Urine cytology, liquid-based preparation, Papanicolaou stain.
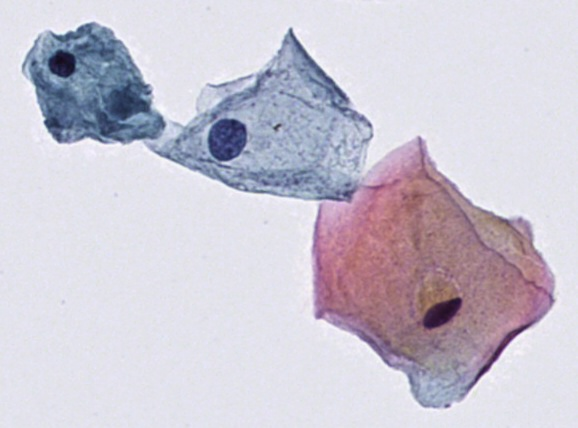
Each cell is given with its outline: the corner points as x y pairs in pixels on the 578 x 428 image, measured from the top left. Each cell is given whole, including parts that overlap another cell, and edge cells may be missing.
Superficial squamous cell at [40 34 23 60 21 70 37 92 37 104 43 112 45 126 56 141 72 144 91 138 104 144 132 144 137 140 151 140 163 132 165 121 153 102 152 88 133 62 129 50 109 29 97 22 86 22 64 34 49 30]
Superficial squamous cell at [371 123 351 106 345 92 305 52 296 32 291 30 285 34 281 50 256 76 238 78 225 84 209 84 202 90 197 103 197 117 187 126 167 124 145 142 148 149 163 159 225 183 235 190 301 200 348 200 362 184 365 176 367 147 373 140]
Superficial squamous cell at [414 138 371 166 346 194 320 201 311 245 313 314 317 320 353 333 368 343 391 367 404 372 409 378 411 392 420 405 425 408 447 408 469 394 470 389 514 337 540 321 553 308 555 278 547 262 533 246 533 230 526 219 502 218 475 208 435 168 424 140]
In this view: 3 superficial squamous cells.